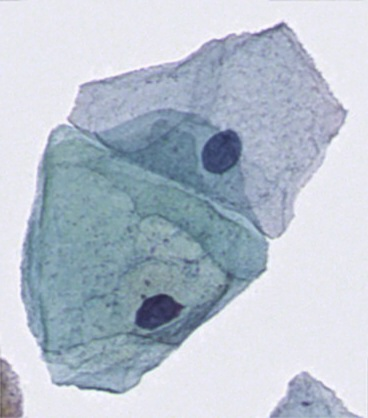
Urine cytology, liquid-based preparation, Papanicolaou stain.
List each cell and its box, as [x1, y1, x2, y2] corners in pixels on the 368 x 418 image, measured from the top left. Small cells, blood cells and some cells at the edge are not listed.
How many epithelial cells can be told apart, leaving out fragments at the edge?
In this view: 2 superficial squamous cells.
- [68, 23, 346, 251]: superficial squamous epithelial cell
- [20, 115, 268, 395]: superficial squamous epithelial cell